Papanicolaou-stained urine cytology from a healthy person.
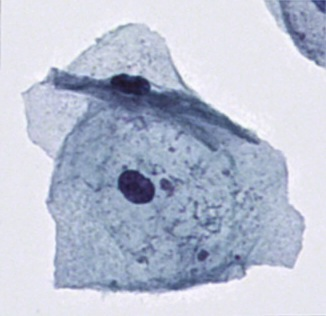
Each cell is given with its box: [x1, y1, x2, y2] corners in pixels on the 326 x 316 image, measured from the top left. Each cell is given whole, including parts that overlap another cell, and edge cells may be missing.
Superficial squamous cell at [24, 21, 248, 189]
Superficial squamous cell at [47, 92, 305, 294]
In this view: 2 superficial squamous cells.